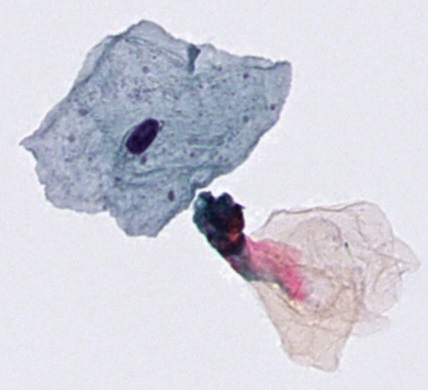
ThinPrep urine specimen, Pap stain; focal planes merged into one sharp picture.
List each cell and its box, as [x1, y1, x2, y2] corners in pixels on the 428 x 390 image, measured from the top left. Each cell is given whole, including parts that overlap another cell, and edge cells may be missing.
Superficial squamous epithelial cell at [22, 21, 292, 237]
Superficial squamous epithelial cell at [226, 201, 419, 373]
In this view: 2 superficial squamous cells.